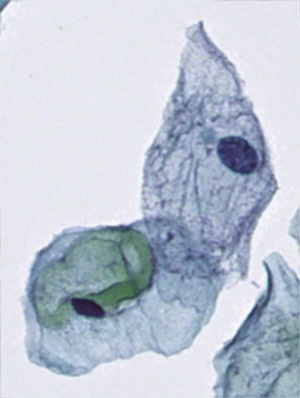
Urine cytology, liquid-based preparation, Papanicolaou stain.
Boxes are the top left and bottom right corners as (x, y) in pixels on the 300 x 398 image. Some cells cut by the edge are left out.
Superficial squamous cells: (140, 21), (278, 286); (22, 217), (226, 377)
In this view: 2 superficial squamous cells.